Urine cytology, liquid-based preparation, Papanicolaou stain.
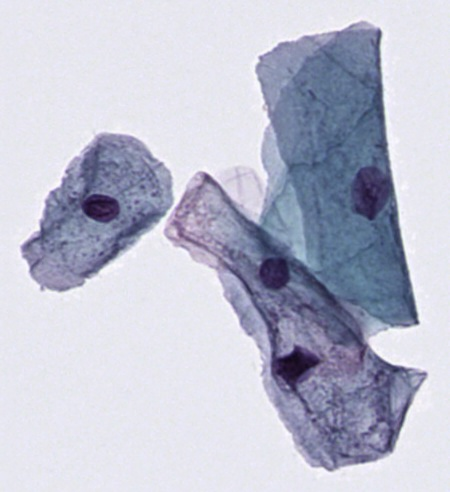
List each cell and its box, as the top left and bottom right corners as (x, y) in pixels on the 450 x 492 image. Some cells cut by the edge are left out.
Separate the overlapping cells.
4 superficial squamous cells.
Superficial squamous epithelial cell at (256, 21), (423, 345)
Superficial squamous epithelial cell at (21, 132), (173, 292)
Superficial squamous epithelial cell at (164, 165), (368, 387)
Superficial squamous epithelial cell at (231, 290), (429, 470)